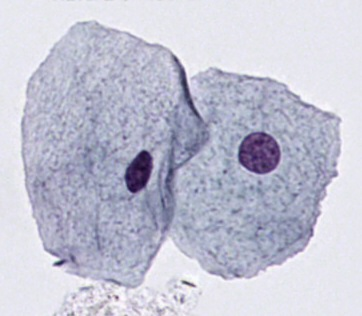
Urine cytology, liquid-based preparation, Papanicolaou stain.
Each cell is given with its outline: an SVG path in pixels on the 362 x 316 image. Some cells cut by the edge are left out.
1. Superficial squamous epithelial cell: d="M89 20L74 25L55 44L27 82V98L21 124L25 188L41 242L63 270L93 280L113 282L125 288H137L143 284L152 260L175 220V174L180 167L204 149L209 138V128L191 100L183 65L171 50Z"
2. Superficial squamous epithelial cell: d="M208 68L190 80L185 104L169 118L171 138L165 155L159 216L162 226L177 248L199 262L205 271L225 280L251 278L269 266L283 264L301 252L310 242L321 214L327 188L337 178V162L341 153V121L337 115L309 105L277 80Z"
2 superficial squamous cells.